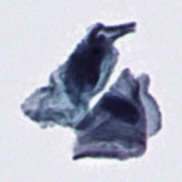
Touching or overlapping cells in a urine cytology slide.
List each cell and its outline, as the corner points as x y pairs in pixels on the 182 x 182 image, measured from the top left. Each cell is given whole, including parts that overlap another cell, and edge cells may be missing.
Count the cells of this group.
2 superficial squamous cells.
Superficial squamous epithelial cell at [135 24 93 25 49 83 22 102 23 113 43 127 79 127 89 111 89 101 103 91 119 62 116 41 125 35 131 35]
Superficial squamous epithelial cell at [145 75 134 75 129 71 122 73 112 89 80 120 75 128 77 138 73 147 73 158 128 161 144 155 148 137 161 129 159 105 149 94]